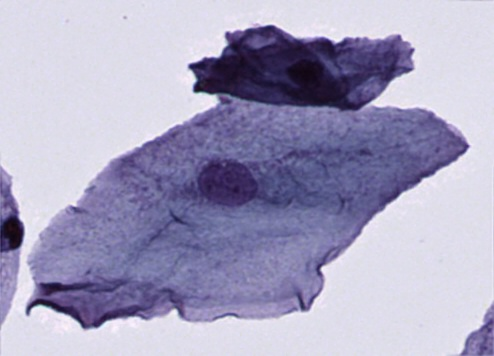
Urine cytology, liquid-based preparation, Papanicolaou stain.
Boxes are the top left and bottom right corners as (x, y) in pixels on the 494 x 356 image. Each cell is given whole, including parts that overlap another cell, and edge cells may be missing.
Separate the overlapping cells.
2 superficial squamous cells.
Superficial squamous cells: (189, 26), (413, 110); (29, 96), (467, 328)